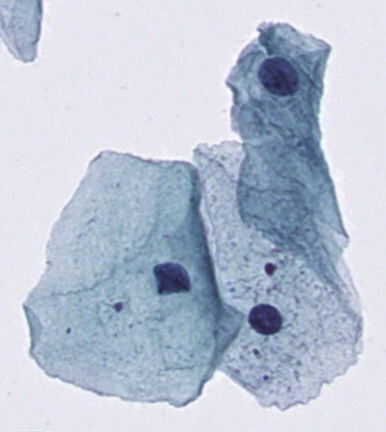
Urine cytology, liquid-based preparation, Papanicolaou stain.
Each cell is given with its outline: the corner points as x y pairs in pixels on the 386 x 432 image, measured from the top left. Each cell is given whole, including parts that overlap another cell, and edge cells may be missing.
Superficial squamous cell at [264 19 259 23 256 37 227 69 225 82 237 108 258 119 291 152 312 154 320 143 321 125 317 107 333 47 326 38 297 25]
Superficial squamous cell at [240 91 231 101 231 117 234 129 245 146 260 163 283 181 305 191 321 192 328 184 330 173 328 175 325 145 319 134 294 107 263 91]
Superficial squamous cell at [260 144 243 160 238 175 236 201 246 226 261 241 291 256 336 290 336 277 347 244 348 216 295 152]
Superficial squamous cell at [201 144 196 147 193 154 195 164 191 183 191 221 206 247 211 268 209 291 203 304 203 313 213 346 215 366 267 408 287 410 297 404 307 404 319 395 324 385 349 370 363 350 361 301 353 286 349 268 343 260 343 250 348 238 341 224 330 178 326 174 305 175 290 154 273 146 236 140]
Superficial squamous cell at [107 150 94 157 86 176 70 203 57 218 45 250 45 272 23 308 31 332 29 356 49 377 65 380 95 394 115 396 127 402 166 402 183 408 199 398 204 385 219 368 243 324 242 315 222 301 217 285 215 264 209 246 209 228 203 214 203 178 195 164 184 160 149 160]
In this view: 5 superficial squamous cells.